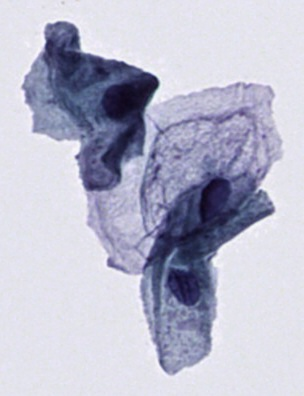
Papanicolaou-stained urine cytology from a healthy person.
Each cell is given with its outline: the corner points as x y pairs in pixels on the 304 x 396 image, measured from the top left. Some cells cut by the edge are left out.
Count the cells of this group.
3 superficial squamous cells.
1. Superficial squamous cell: [50 22 44 27 46 44 33 62 30 73 22 84 22 92 33 112 32 128 36 133 58 140 80 140 82 142 78 156 82 185 88 192 97 192 113 185 127 163 142 152 146 137 144 112 158 87 158 80 148 72 122 62 103 60 83 52 80 49 80 37 74 24]
2. Superficial squamous cell: [273 89 261 84 240 82 174 97 150 106 137 127 126 132 116 142 110 155 110 174 107 181 86 190 88 226 95 231 106 248 109 267 125 274 142 274 174 256 185 260 209 258 226 240 257 219 270 214 271 210 263 199 264 192 260 186 271 165 284 152 272 114]
3. Superficial squamous cell: [182 208 156 235 150 258 140 277 140 298 150 338 156 346 158 361 163 370 172 376 201 361 212 349 212 327 218 314 218 273 210 262 210 256 222 244 221 236 211 226 186 226 182 220]